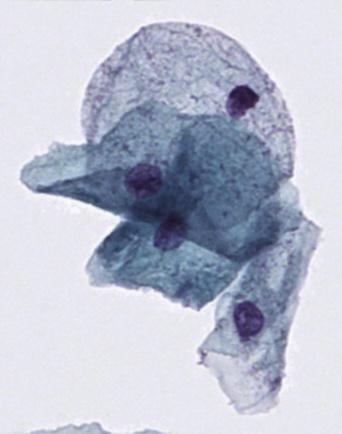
ThinPrep urine specimen, Pap stain; focal planes merged into one sharp picture.
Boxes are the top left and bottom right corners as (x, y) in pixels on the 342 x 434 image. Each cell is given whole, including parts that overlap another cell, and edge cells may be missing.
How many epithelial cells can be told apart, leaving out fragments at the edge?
In this view: 4 superficial squamous cells.
Superficial squamous cells: (82, 21), (294, 229); (20, 100), (284, 262); (86, 117), (302, 312); (197, 199), (321, 415)